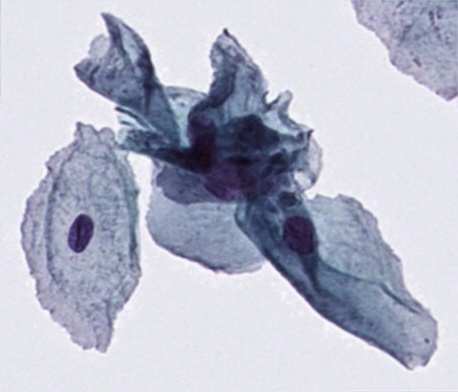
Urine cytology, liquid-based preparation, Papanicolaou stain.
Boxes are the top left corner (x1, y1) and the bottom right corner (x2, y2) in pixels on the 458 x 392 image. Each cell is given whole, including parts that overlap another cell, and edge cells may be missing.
Superficial squamous cell at x1=145, y1=92, x2=323, y2=274
Superficial squamous cell at x1=21, y1=122, x2=141, y2=352
Superficial squamous cell at x1=237, y1=192, x2=437, y2=370
3 superficial squamous cells.